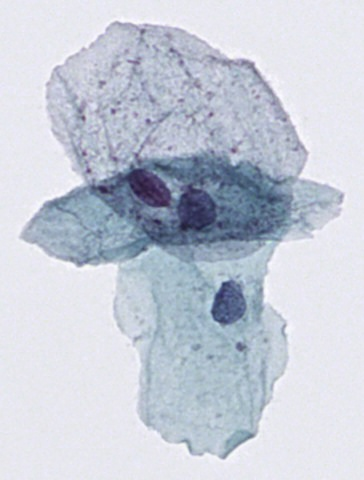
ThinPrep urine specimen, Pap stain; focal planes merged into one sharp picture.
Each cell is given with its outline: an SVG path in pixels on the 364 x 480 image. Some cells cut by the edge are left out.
1. Superficial squamous epithelial cell: d="M54 69L46 84V106L55 136L67 151L73 168L86 180L88 188L114 212L135 225L151 243L167 250L195 254L223 242L263 240L275 243L288 238L296 201V184L300 180L308 153L300 144L278 96L251 61L246 58H228L200 38L181 29L154 24L139 26L130 22H113L100 38Z"
2. Superficial squamous epithelial cell: d="M92 184L101 197L131 219L152 244L179 258L197 262L237 258L259 244L274 246L282 240L306 238L338 216L344 198L340 190L297 178H276L251 164H232L223 157L208 152L183 158L145 156L124 171Z"
3. Superficial squamous epithelial cell: d="M169 191L157 174L145 169H136L107 180L84 184L62 197L48 200L25 225L21 238L38 245L49 256L77 266H101L130 260L155 244L156 230L164 219L169 204Z"
4. Superficial squamous epithelial cell: d="M218 234L204 240H176L159 244L120 264L112 311L121 332L130 338L140 353L142 368L138 414L145 425L172 444L186 445L193 454H214L219 458H226L236 447L258 434L260 416L272 398L275 382L284 374L288 364L286 320L280 312L264 302L262 290L276 242Z"
In this view: 4 superficial squamous cells.